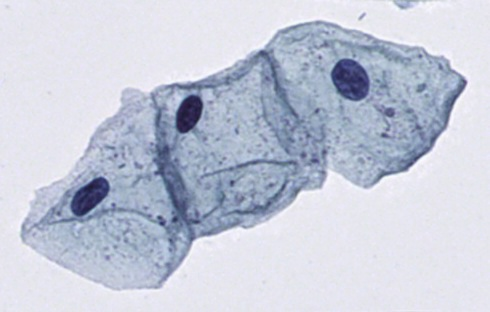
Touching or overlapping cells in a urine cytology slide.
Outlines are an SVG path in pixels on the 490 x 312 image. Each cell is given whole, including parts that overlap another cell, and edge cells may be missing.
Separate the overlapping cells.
In this view: 3 superficial squamous cells.
- d="M279 30L263 52L265 118L291 158L312 166H324L361 188H373L383 177L401 174L429 152L448 125L454 101L466 86L467 80L457 74L446 59L427 54L421 46H405L383 41L325 20H314Z": superficial squamous cell
- d="M267 50H255L231 67L197 82L163 84L147 96L153 120V158L157 174L183 228L191 237L200 238L229 228H251L289 206L301 190L321 188L329 168V126L325 116L312 97L292 87L275 56Z": superficial squamous cell
- d="M127 88L121 94L119 111L95 131L85 154L63 179L38 189L29 214L21 226V238L27 245L63 268H69L109 288H159L178 268L191 247L195 236L197 207L193 190L173 151L174 125L157 110L149 94L135 88Z": superficial squamous cell